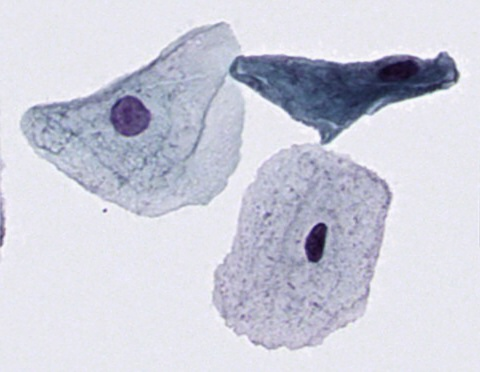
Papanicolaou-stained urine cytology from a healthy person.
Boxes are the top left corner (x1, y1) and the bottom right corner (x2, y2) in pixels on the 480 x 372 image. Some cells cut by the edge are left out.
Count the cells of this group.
3 superficial squamous cells.
Superficial squamous cells: x1=230, y1=53, x2=460, y2=144; x1=20, y1=22, x2=244, y2=216; x1=212, y1=144, x2=392, y2=350